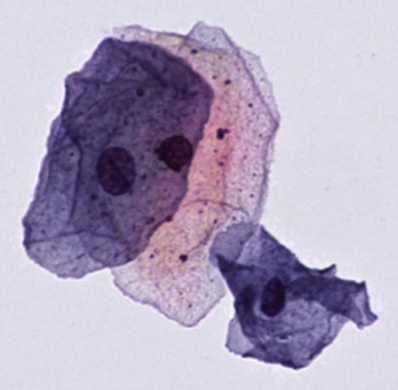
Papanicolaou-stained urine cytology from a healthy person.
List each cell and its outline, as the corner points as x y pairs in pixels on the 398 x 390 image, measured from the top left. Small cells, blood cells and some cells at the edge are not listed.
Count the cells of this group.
Cells identified: 3 superficial squamous cells.
- [180 56 146 43 129 44 117 39 107 39 86 67 66 77 63 111 49 131 47 155 41 163 35 197 23 219 23 247 29 259 64 279 81 279 97 269 118 267 134 260 142 253 156 229 175 217 188 188 191 162 205 133 213 96 209 83]: superficial squamous epithelial cell
- [206 23 197 24 185 37 145 35 135 39 106 38 81 71 71 73 65 80 65 103 62 116 71 123 85 152 75 188 73 217 88 255 97 267 109 267 112 270 113 282 121 293 139 304 157 309 160 314 183 327 195 327 225 297 245 250 259 231 259 219 267 203 269 173 275 156 275 135 279 129 279 113 271 81 255 53 235 44 222 29]: superficial squamous epithelial cell
- [211 247 211 264 223 275 235 298 235 315 228 325 225 338 228 351 233 354 292 369 303 369 341 333 347 323 363 329 377 321 371 311 369 293 361 281 342 279 335 267 311 269 305 266 263 227 247 223 234 225 220 234]: superficial squamous epithelial cell